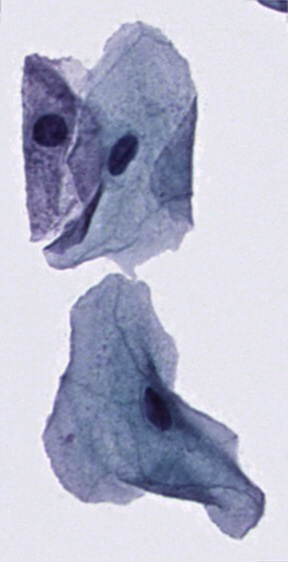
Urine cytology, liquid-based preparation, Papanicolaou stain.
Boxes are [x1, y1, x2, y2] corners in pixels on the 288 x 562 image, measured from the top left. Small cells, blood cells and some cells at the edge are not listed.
- [22, 53, 102, 247]: superficial squamous epithelial cell
- [44, 21, 198, 271]: superficial squamous epithelial cell
- [42, 273, 266, 539]: superficial squamous epithelial cell
Cells identified: 3 superficial squamous cells.